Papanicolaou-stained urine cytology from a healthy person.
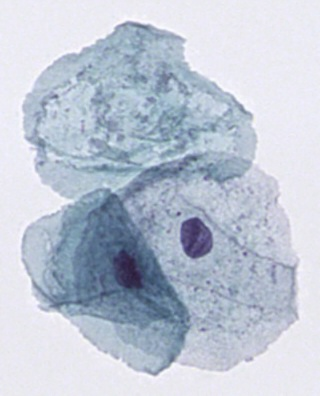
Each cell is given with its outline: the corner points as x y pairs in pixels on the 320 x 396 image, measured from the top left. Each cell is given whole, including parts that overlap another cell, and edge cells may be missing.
- [23 102 24 136 38 152 34 162 37 174 46 186 64 198 72 200 97 192 117 192 122 197 129 188 150 180 232 180 252 166 258 144 249 111 230 94 208 79 198 76 187 66 184 60 183 39 172 32 142 22 123 22 110 36 56 61 42 72]: superficial squamous cell
- [92 196 92 210 78 244 75 265 78 294 92 314 152 339 168 351 172 360 178 360 186 366 217 372 254 359 297 320 298 256 292 248 290 223 278 202 278 185 275 180 254 167 252 162 226 154 192 156 146 169 117 196]: superficial squamous cell
- [30 225 22 242 22 258 32 278 34 296 42 309 61 313 74 322 100 350 112 354 135 370 156 376 176 360 188 328 186 308 164 275 153 248 137 231 118 196 108 192 88 194]: superficial squamous cell
In this view: 3 superficial squamous cells.